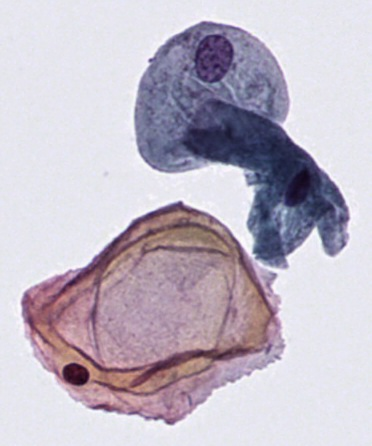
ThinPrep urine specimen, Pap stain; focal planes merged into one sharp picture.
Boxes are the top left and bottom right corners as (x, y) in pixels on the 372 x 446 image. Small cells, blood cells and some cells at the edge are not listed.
- (135, 21), (290, 174): superficial squamous cell
- (184, 98), (349, 269): superficial squamous cell
- (22, 202), (284, 425): superficial squamous cell
In this view: 3 superficial squamous cells.